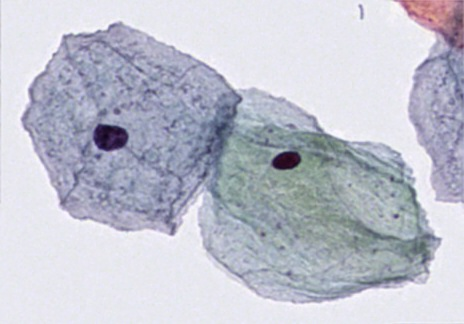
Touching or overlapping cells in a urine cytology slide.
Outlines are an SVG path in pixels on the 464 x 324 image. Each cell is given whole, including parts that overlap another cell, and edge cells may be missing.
1. Superficial squamous epithelial cell: d="M66 35L43 72L29 86L30 102L22 114V124L32 138L37 156L58 193L61 209L77 220L98 221L124 232L159 230L164 234H176L183 216L216 174L232 134L234 117L240 103L239 94L232 90L224 77L204 62L178 52L124 23L117 22L98 32Z"
2. Superficial squamous epithelial cell: d="M225 95L207 128L200 170L206 188V199L198 210L202 242L211 259L220 268L260 297L295 304L339 300L371 288H398L427 282L430 264L440 246V240L418 202L416 178L412 168L397 151L381 142H347L327 135L320 130L314 116L292 102L272 96L264 90L246 88L240 92L231 90Z"
Cells identified: 2 superficial squamous cells.